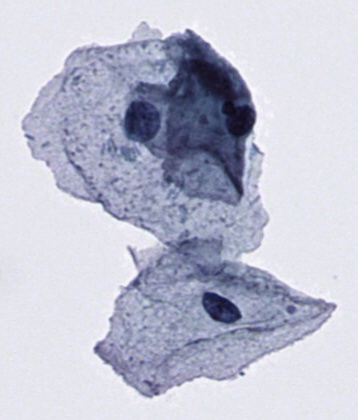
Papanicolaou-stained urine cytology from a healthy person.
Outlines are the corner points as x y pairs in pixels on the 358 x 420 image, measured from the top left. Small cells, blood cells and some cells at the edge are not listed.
- [189 27 181 35 170 35 164 45 166 59 176 70 172 79 161 87 146 83 135 85 126 95 126 104 132 110 142 139 162 159 166 182 203 199 221 200 237 205 244 189 244 150 256 120 256 96 242 74 215 51 199 32]: superficial squamous epithelial cell
- [73 50 65 60 63 70 41 88 32 108 21 122 29 151 33 157 52 169 62 191 79 200 98 202 117 219 143 228 190 259 198 274 208 274 224 260 241 258 254 252 261 244 263 230 269 222 269 215 259 196 259 174 263 154 254 147 246 146 245 118 235 98 215 92 201 72 203 57 210 57 221 71 228 67 224 59 191 30 163 38 156 29 145 23 133 32 131 40 125 44 92 44]: superficial squamous epithelial cell
- [334 304 293 290 260 268 238 260 224 260 215 242 188 238 176 244 143 248 134 252 133 262 139 272 132 283 119 292 109 321 109 332 96 344 95 354 107 362 133 390 153 398 197 378 236 379 259 358 295 344 297 340 322 327 334 312]: superficial squamous epithelial cell
3 superficial squamous cells.